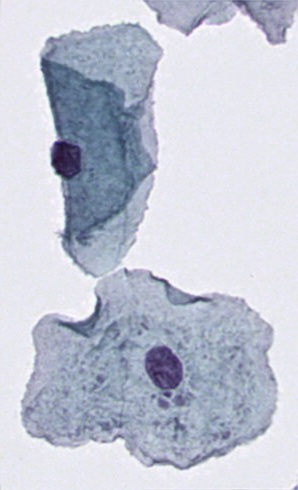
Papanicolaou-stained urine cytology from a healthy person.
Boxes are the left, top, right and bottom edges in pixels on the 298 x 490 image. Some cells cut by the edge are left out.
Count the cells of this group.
Cells identified: 2 superficial squamous cells.
Superficial squamous cells: left=39, top=23, right=163, bottom=277; left=21, top=269, right=279, bottom=469